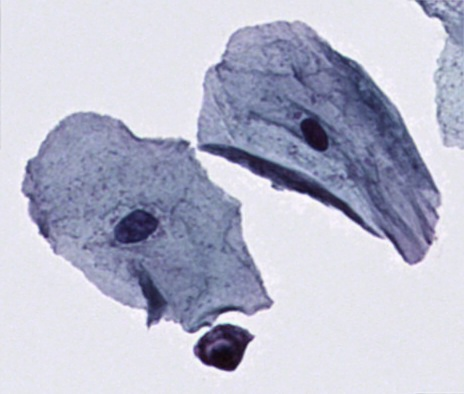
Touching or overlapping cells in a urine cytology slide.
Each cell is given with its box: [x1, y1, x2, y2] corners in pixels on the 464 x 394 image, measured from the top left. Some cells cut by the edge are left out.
1. Superficial squamous epithelial cell: [196, 21, 442, 265]
2. Superficial squamous epithelial cell: [22, 111, 272, 332]
In this view: 2 superficial squamous cells.